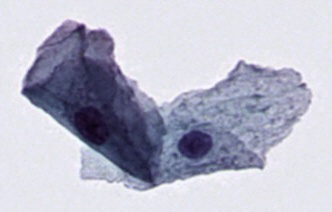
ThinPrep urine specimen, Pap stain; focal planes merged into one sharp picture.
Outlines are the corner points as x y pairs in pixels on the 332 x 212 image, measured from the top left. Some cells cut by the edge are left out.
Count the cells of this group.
In this view: 2 superficial squamous cells.
1. Superficial squamous epithelial cell: [64 22 47 37 36 54 36 60 24 78 23 94 34 105 49 113 56 122 75 133 86 145 108 158 122 173 150 182 164 140 164 120 160 108 126 78 116 64 111 35 104 30 86 30 78 21]
2. Superficial squamous epithelial cell: [313 93 303 83 298 71 273 71 270 67 260 68 239 61 226 80 216 84 212 90 187 92 148 113 132 114 117 107 104 107 83 145 80 177 86 182 121 184 134 192 143 192 165 183 185 181 205 173 263 170 267 155 289 139 293 126 310 108]